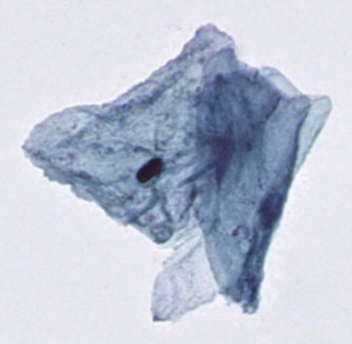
ThinPrep urine specimen, Pap stain; focal planes merged into one sharp picture.
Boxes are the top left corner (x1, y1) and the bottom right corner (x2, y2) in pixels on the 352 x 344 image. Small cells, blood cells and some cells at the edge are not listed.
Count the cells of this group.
In this view: 2 superficial squamous cells.
1. Superficial squamous cell: x1=177, y1=64, x2=310, y2=303
2. Superficial squamous cell: x1=22, y1=24, x2=332, y2=322